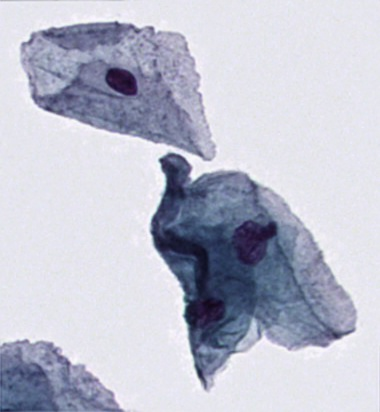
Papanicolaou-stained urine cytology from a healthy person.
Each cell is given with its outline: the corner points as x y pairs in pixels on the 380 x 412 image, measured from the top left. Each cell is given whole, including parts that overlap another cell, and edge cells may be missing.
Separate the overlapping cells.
Cells identified: 4 superficial squamous cells.
Superficial squamous cell at [20 49 20 58 28 76 32 99 42 109 93 128 172 146 207 162 212 162 215 158 216 149 204 114 196 64 185 37 179 32 154 30 150 26 134 26 124 22 74 24 64 28 39 30 30 36]
Superficial squamous cell at [164 152 157 159 165 173 166 184 151 214 149 235 157 264 184 295 184 283 198 268 197 259 184 252 164 257 156 250 150 224 168 189 192 182 190 166 185 159 175 152]
Superficial squamous cell at [168 189 150 224 156 250 166 258 174 253 184 252 197 259 197 272 188 285 188 292 192 296 221 305 234 313 248 315 267 340 287 350 330 345 354 332 358 314 353 301 326 266 322 250 308 228 277 193 256 184 244 172 237 170 207 173 193 182]
Superficial squamous cell at [225 248 205 253 196 271 184 283 182 314 188 326 188 342 194 356 196 375 207 390 213 389 232 354 248 351 262 338 254 317 256 287 245 265]